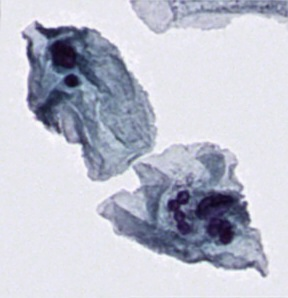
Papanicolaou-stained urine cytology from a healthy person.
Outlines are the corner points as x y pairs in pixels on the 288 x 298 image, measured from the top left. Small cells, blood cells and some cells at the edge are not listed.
- [34 21 22 33 26 39 26 55 30 62 26 97 29 110 46 128 81 147 84 165 92 181 105 181 122 174 135 160 150 152 156 143 156 119 146 91 127 69 115 44 96 30 72 25 44 27]: superficial squamous epithelial cell
- [96 209 100 217 110 221 120 237 136 241 162 255 176 257 184 263 208 261 220 269 232 271 266 271 268 268 262 233 250 225 250 214 242 187 232 177 236 167 235 156 214 143 200 141 191 145 174 145 138 159 134 171 140 179 139 187 133 191 114 193 104 199]: superficial squamous epithelial cell
In this view: 2 superficial squamous cells.